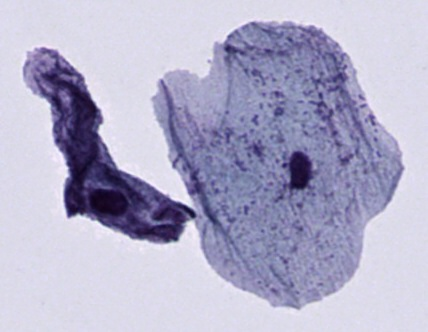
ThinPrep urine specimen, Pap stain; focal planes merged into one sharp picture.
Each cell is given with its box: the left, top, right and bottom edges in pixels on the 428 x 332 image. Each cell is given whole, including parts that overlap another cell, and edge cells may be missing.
Superficial squamous cells: left=20, top=45, right=127, bottom=190; left=152, top=22, right=402, bottom=308; left=64, top=159, right=200, bottom=245
Cells identified: 3 superficial squamous cells.